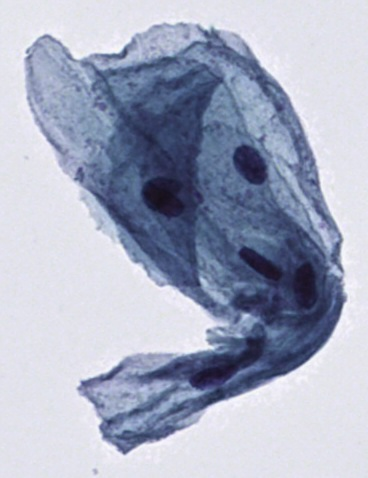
ThinPrep urine specimen, Pap stain; focal planes merged into one sharp picture.
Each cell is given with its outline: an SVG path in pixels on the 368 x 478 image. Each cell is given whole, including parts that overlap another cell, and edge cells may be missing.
Superficial squamous cell at d="M35 37L26 53L25 75L48 143L62 163L66 177L101 227L163 292L201 287L197 225L199 177L207 123L223 80L218 66L200 62H174L164 59L107 64L81 54L52 35L43 34Z"
Superficial squamous cell at d="M85 60L92 81L114 118L161 167L190 207L214 222L278 237L293 250L331 272H342L345 269L346 239L329 205L313 145L286 89L256 56L255 48L242 35L229 30L211 31L192 23L173 22L157 27L146 37Z"
Superficial squamous cell at d="M124 158L115 167L113 203L117 216L190 300L210 317L218 319L222 324L224 320L255 323L275 319L306 302L326 278L329 266L328 252L292 218L278 197L270 171L269 150L255 132L216 120H203L157 139Z"
Superficial squamous cell at d="M308 243L294 245L286 250L270 283L267 299L260 307L226 322L219 329L220 344L228 355L259 376L281 382L329 345L341 328L345 277L322 251Z"
Superficial squamous cell at d="M290 356L284 348L264 334L240 332L209 347H163L135 353L109 366L101 375L80 383L79 392L87 402L100 435L113 448L130 456L134 447L158 442L188 424L217 414L245 398L268 390L285 376L291 364Z"
In this view: 5 superficial squamous cells.